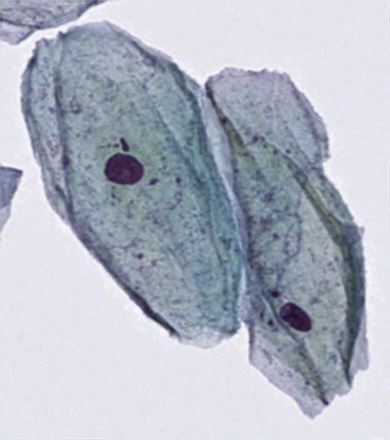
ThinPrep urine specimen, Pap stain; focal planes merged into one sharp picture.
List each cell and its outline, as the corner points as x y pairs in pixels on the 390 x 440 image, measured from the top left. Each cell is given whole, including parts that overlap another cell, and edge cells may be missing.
Superficial squamous cell at [39 41 21 78 21 110 29 130 35 160 41 168 47 199 108 275 148 318 181 344 205 350 216 347 234 335 241 324 239 304 247 284 247 252 210 142 205 121 206 99 201 86 169 57 149 48 110 22 73 26 57 37]
Superficial squamous cell at [225 68 213 74 205 83 195 121 186 136 179 140 189 176 203 202 216 247 223 256 237 258 243 266 243 290 235 302 234 310 237 320 245 322 249 328 249 360 274 385 294 397 305 413 313 416 335 397 347 394 356 374 369 366 363 231 356 225 337 189 323 172 323 166 329 158 327 129 290 76 285 72 271 70 253 72]
Superficial squamous cell at [225 68 208 79 203 86 203 99 199 110 203 129 189 152 193 176 205 199 216 233 228 221 236 234 243 260 245 288 235 303 235 314 249 329 249 361 269 381 287 392 306 415 313 418 333 398 349 392 355 375 370 366 371 349 367 340 365 311 367 282 363 231 323 171 323 165 329 157 327 128 305 94 284 72]
3 superficial squamous cells.